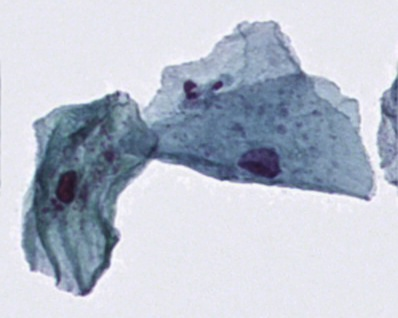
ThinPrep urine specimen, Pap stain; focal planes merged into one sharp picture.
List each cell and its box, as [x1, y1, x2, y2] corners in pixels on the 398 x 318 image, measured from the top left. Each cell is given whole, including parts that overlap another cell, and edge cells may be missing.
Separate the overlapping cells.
Cells identified: 2 superficial squamous cells.
- [122, 21, 374, 199]: superficial squamous epithelial cell
- [21, 91, 157, 297]: superficial squamous epithelial cell